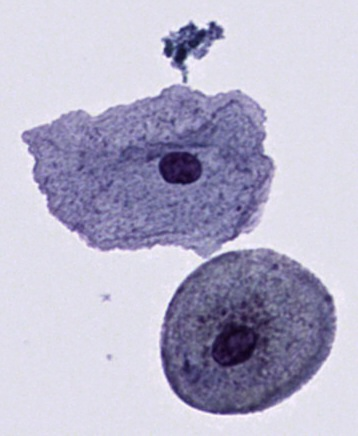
Touching or overlapping cells in a urine cytology slide.
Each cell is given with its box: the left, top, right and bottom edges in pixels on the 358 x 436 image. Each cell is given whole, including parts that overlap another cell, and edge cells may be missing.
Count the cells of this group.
2 superficial squamous cells.
Superficial squamous epithelial cell at left=21, top=86, right=275, bottom=258
Superficial squamous epithelial cell at left=159, top=248, right=337, bottom=414